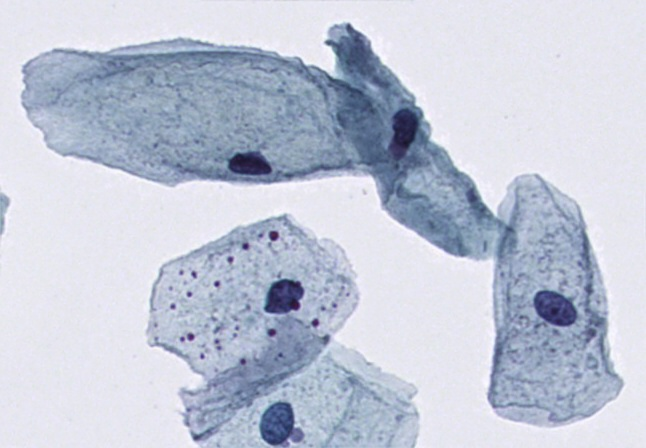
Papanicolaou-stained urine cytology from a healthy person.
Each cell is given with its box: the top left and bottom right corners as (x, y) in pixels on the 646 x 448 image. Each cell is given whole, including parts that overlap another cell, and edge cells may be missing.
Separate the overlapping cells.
In this view: 5 superficial squamous cells.
Superficial squamous cells: (325, 22), (431, 190); (21, 38), (387, 186); (487, 174), (623, 428); (145, 214), (359, 390); (179, 320), (421, 448)